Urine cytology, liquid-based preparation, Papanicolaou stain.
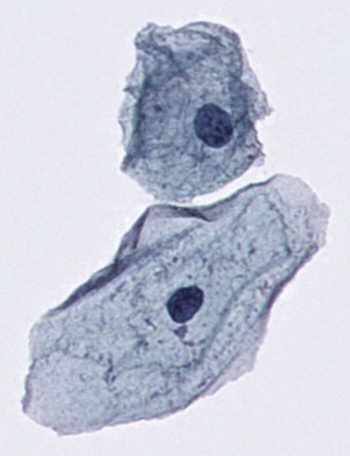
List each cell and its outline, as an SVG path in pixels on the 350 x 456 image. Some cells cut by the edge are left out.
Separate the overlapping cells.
In this view: 2 superficial squamous cells.
1. Superficial squamous epithelial cell: d="M221 24L205 20L191 22L183 28L149 24L135 37L137 62L125 84L127 99L119 114L125 148L121 172L160 202L186 204L197 196L222 189L263 161V146L257 137L255 122L257 119L270 115L271 108L257 84L255 74L247 64L239 36Z"
2. Superficial squamous epithelial cell: d="M328 206L303 181L284 174L243 187L227 200L215 204L187 206L172 202L153 203L121 238L115 262L97 270L64 303L45 312L31 328V366L25 378V395L21 404L24 412L31 420L53 428L57 434L93 432L115 424L157 420L176 414L197 399L210 395L226 383L251 371L257 360L259 346L265 338L274 302L297 274V270L307 264L325 243L329 222Z"